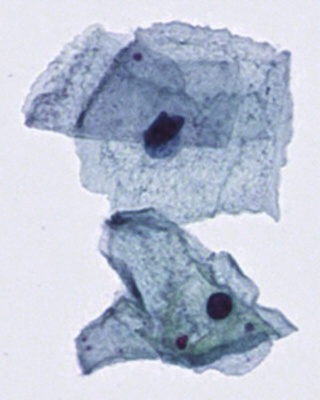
ThinPrep urine specimen, Pap stain; focal planes merged into one sharp picture.
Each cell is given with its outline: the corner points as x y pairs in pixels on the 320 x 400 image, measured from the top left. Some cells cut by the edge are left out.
Superficial squamous cell at [26 123 26 129 31 133 94 135 226 150 247 107 250 90 249 65 245 61 202 63 176 58 159 52 137 33 107 35 103 33 99 24 94 23 84 29 41 75]
Superficial squamous cell at [144 26 119 49 76 118 74 145 84 184 103 198 114 222 128 230 186 224 207 217 222 217 240 209 273 211 282 217 280 177 288 162 293 133 289 49 272 42 253 41 223 27 173 22]
Superficial squamous cell at [75 352 83 372 88 375 110 364 128 360 169 363 246 376 260 364 280 339 294 332 298 325 283 311 268 308 261 303 254 281 230 254 211 249 150 208 129 207 116 211 103 221 98 233 102 253 119 280 119 293 81 330 75 343]
In this view: 3 superficial squamous cells.